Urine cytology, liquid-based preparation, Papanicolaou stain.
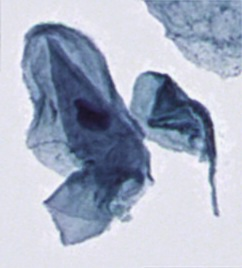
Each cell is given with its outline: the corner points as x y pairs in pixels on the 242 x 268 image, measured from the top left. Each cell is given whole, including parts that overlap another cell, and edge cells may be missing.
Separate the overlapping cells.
3 superficial squamous cells.
- [35 24 25 38 21 60 23 80 33 103 33 119 25 138 28 148 47 168 67 178 77 174 85 175 108 190 115 190 130 180 148 181 149 152 143 144 141 130 127 114 123 98 113 83 107 63 96 43 81 30 63 24]: superficial squamous cell
- [139 74 133 86 129 114 140 134 157 146 183 152 200 161 210 169 213 184 217 146 215 127 205 106 191 100 165 72 149 70]: superficial squamous cell
- [155 174 145 168 129 164 78 168 50 192 43 203 58 225 65 245 73 247 99 237 105 230 125 220 152 192 156 181]: superficial squamous cell